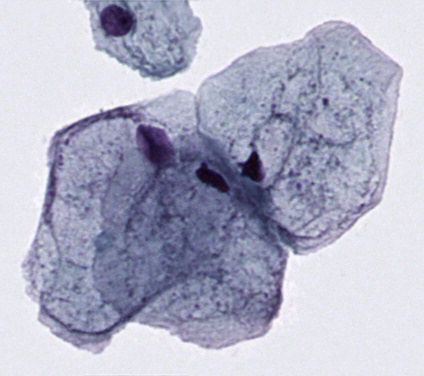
Papanicolaou-stained urine cytology from a healthy person.
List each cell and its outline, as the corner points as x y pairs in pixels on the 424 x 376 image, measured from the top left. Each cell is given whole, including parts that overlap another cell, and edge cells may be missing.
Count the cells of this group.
In this view: 3 superficial squamous cells.
Superficial squamous cell at [342 20 324 22 309 31 302 40 250 51 200 84 196 94 198 130 192 136 182 138 175 144 178 157 197 157 214 178 229 189 236 206 251 219 263 237 282 244 300 256 308 256 327 247 382 200 388 176 402 69 353 25]
Superficial squamous cell at [185 90 174 90 158 98 131 106 111 108 82 118 58 130 50 141 46 152 48 186 35 240 22 264 26 292 38 304 38 320 57 337 82 350 106 350 114 334 123 329 128 321 139 320 152 304 195 275 223 266 236 244 237 225 240 220 250 221 262 237 282 246 282 238 272 214 270 194 238 172 220 140 202 132 198 100]
Superficial squamous cell at [132 143 125 148 105 200 99 241 93 254 91 269 97 294 106 305 134 322 157 330 173 330 202 348 242 347 249 342 257 342 269 329 272 334 282 314 292 251 291 235 278 206 258 187 243 164 210 135]